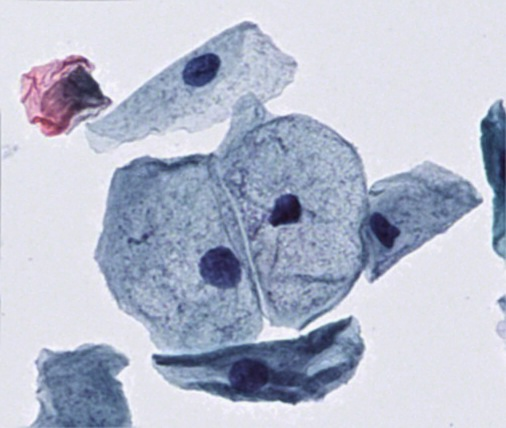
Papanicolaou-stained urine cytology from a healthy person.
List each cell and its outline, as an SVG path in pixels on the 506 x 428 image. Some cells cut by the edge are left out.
- d="M297 65L292 57L283 54L257 25L251 22L239 23L166 67L109 113L91 120L87 125L89 144L95 152L106 154L121 144L168 132H199L229 118L232 122L249 126L264 116L263 102L281 94L291 83L297 72Z": superficial squamous cell
- d="M245 102L236 109L223 144L213 158L215 172L247 236L249 260L259 284L261 304L267 321L281 328H303L345 298L361 275V222L367 210V182L363 163L357 148L331 127L303 114L272 116L263 106Z": superficial squamous cell
- d="M476 187L461 176L431 162H423L410 172L387 176L373 182L366 192L361 215L355 224L357 255L365 277L369 281H377L401 258L443 234L461 217L483 204V198Z": superficial squamous cell
- d="M207 154L175 158L141 156L131 164L121 166L111 179L103 231L95 248V261L120 309L138 319L147 328L157 348L169 352H208L221 346L251 342L260 335L263 326L257 275L261 248L242 220L235 194L219 161Z": superficial squamous cell
- d="M365 343L358 320L349 317L298 338L231 346L196 356L155 354L151 361L153 368L178 388L205 392L221 400L242 404H302L323 400L333 390L345 386L363 360Z": superficial squamous cell
In this view: 5 superficial squamous cells.